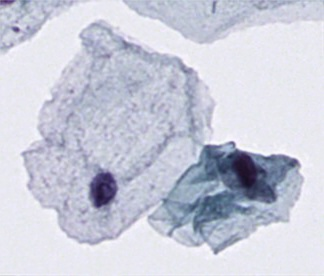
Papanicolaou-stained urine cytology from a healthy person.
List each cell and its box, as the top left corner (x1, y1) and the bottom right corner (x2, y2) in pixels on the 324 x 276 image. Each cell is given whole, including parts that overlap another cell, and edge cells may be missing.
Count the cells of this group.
Cells identified: 2 superficial squamous cells.
- x1=22, y1=20, x2=214, y2=244: superficial squamous epithelial cell
- x1=148, y1=142, x2=304, y2=254: superficial squamous epithelial cell